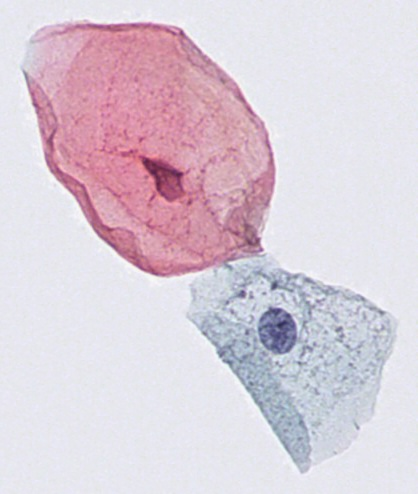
ThinPrep urine specimen, Pap stain; focal planes merged into one sharp picture.
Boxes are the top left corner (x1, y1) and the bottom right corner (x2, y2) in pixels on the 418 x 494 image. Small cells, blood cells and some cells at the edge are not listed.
1. Superficial squamous cell: x1=23, y1=21, x2=275, y2=277
2. Superficial squamous cell: x1=187, y1=251, x2=397, y2=471
Cells identified: 2 superficial squamous cells.